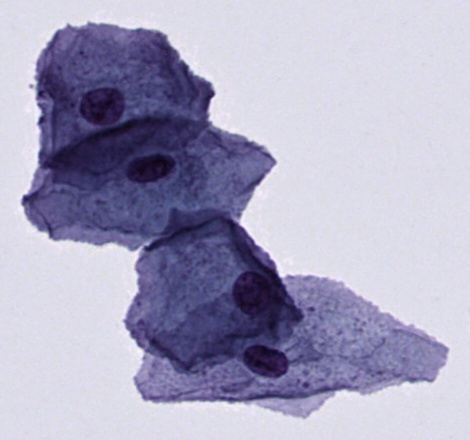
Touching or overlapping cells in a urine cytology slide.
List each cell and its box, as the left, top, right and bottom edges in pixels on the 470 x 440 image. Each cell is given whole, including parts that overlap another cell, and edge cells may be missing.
1. Superficial squamous cell: left=35, top=24, right=215, bottom=194
2. Superficial squamous cell: left=21, top=116, right=275, bottom=250
3. Superficial squamous cell: left=125, top=210, right=301, bottom=368
4. Superficial squamous cell: left=133, top=272, right=449, bottom=418
Cells identified: 4 superficial squamous cells.